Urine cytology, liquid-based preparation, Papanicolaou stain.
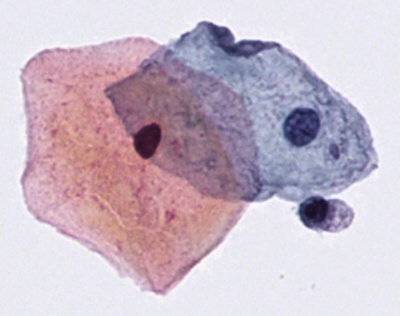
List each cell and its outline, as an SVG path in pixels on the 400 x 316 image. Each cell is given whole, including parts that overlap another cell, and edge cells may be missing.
1. Superficial squamous epithelial cell: d="M108 90V97L134 150L141 157L160 164L208 196L238 202H264L272 196H278L290 202H299L308 196H333L342 193L354 182L372 174L378 167V155L374 150L370 128L359 111L316 76L298 56L276 42L237 40L228 29L211 22H200L196 28L176 38L167 48H160L137 71Z"
2. Superficial squamous epithelial cell: d="M34 55L26 62L21 74L28 142L26 167L22 176L26 208L36 219L99 254L114 270L142 289L159 296L172 292L180 280L222 242L243 216L247 204L272 196V190L262 176L254 128L244 102L220 81L190 67L169 48H163L149 38H122L79 48H48Z"
3. Urothelial cell: d="M298 208L300 222L318 232H342L354 220V212L342 200L310 196L302 201Z"
Cells identified: 2 superficial squamous cells and 1 urothelial cell.